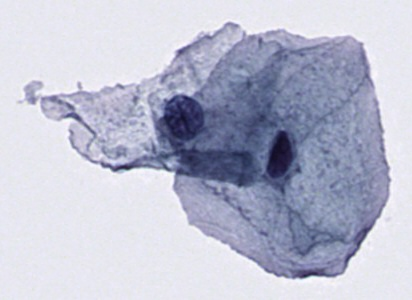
Touching or overlapping cells in a urine cytology slide.
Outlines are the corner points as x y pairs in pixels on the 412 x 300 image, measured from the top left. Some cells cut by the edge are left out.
1. Superficial squamous epithelial cell: [290 145 290 138 280 124 276 104 280 87 278 53 266 35 248 36 240 25 228 22 217 31 200 34 177 53 165 71 150 80 132 86 110 86 98 92 76 92 66 96 52 94 44 96 40 102 40 108 48 118 70 122 70 144 83 157 111 172 150 168 213 182 254 184 267 175 274 158]
2. Superficial squamous epithelial cell: [248 36 236 44 215 68 196 98 197 120 179 132 180 151 176 160 174 190 193 227 228 245 240 255 254 260 266 272 292 280 310 276 338 276 346 270 349 260 358 252 390 194 390 172 384 152 384 130 366 52 356 38 349 36 302 38 282 30]
In this view: 2 superficial squamous cells.